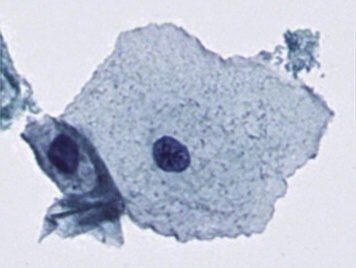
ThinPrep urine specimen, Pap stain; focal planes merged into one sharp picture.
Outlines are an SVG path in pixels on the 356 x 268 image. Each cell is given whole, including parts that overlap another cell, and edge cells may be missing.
1. Superficial squamous cell: d="M119 35L114 52L98 66L60 118L90 168L92 193L96 198L103 200L118 198L128 218L136 225L178 242L234 238L262 232L273 216L276 201L288 190L287 178L319 152L321 138L334 118L329 105L316 92L281 67L277 56L270 52H261L250 58H223L204 48L191 34L170 22L150 24L127 30Z"
2. Superficial squamous cell: d="M32 118L25 126L22 138L34 150L40 170L64 192L61 199L83 219L82 232H89L102 221H120L124 204L90 138L60 118Z"
3. Superficial squamous cell: d="M44 219V236L89 235L115 247L124 246L123 210L118 201L109 194L90 192L50 207Z"
In this view: 3 superficial squamous cells.